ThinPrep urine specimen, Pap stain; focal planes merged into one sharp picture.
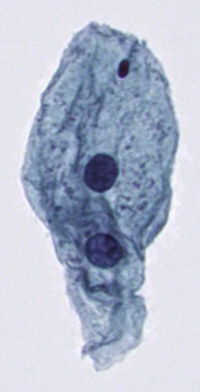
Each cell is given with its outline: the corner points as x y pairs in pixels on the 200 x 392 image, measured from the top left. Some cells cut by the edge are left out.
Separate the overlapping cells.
In this view: 2 superficial squamous cells.
1. Superficial squamous epithelial cell: [95 22 79 31 62 55 58 72 42 95 22 166 22 186 35 212 50 228 60 257 77 254 99 266 106 266 127 249 145 251 166 224 172 200 170 180 180 135 168 78 146 44 132 34]
2. Superficial squamous epithelial cell: [43 182 38 192 48 222 53 252 68 273 70 297 95 373 106 376 127 363 141 347 146 314 143 294 145 240 137 228 119 216 97 192 82 187 63 188 51 181]